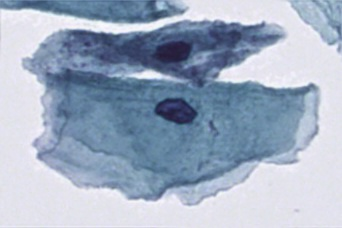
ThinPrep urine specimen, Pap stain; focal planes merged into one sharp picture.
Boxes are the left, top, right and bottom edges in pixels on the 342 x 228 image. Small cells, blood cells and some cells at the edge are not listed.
Superficial squamous cells: left=117, top=20, right=287, bottom=86; left=20, top=28, right=156, bottom=95; left=35, top=68, right=321, bottom=206
3 superficial squamous cells.